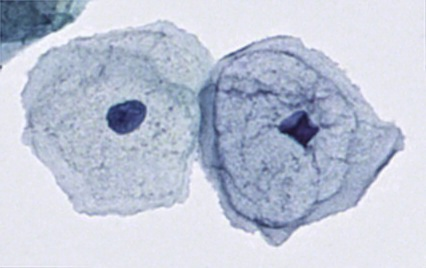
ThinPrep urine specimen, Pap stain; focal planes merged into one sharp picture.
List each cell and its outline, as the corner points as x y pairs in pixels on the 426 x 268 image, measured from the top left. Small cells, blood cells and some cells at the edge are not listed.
- [172 22 158 20 137 28 120 28 102 34 79 36 67 44 47 50 29 74 21 93 25 109 22 142 51 170 78 213 86 216 134 216 155 208 175 206 185 202 189 197 191 167 208 150 215 137 219 70 209 50 197 38]: superficial squamous epithelial cell
- [295 36 265 38 222 57 213 69 209 82 197 94 197 162 218 192 221 208 232 225 245 232 261 233 272 246 283 244 299 226 314 223 355 206 405 142 401 130 377 117 364 100 361 90 336 63 318 51 308 49]: superficial squamous epithelial cell
Cells identified: 2 superficial squamous cells.